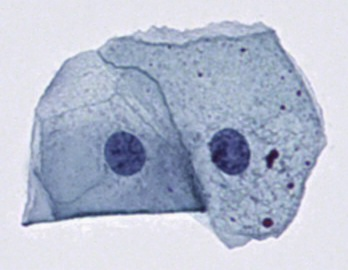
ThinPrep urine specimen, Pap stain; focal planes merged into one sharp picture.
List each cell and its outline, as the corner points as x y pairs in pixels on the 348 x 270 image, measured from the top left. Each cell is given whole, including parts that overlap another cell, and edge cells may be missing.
Superficial squamous epithelial cell at [112 37 97 51 97 57 114 73 114 83 118 92 153 131 155 141 150 150 150 171 169 190 177 207 202 218 209 230 214 231 219 240 231 249 238 249 250 241 274 239 285 232 298 213 306 191 306 181 326 147 328 137 322 109 314 97 314 91 295 61 281 46 275 31 260 21 250 25 238 21 218 21 196 29 152 27 131 35]
Superficial squamous epithelial cell at [68 59 36 105 28 168 28 195 22 223 37 225 78 217 130 213 192 213 202 217 206 213 206 196 194 174 190 152 177 133 165 95 155 79 140 69 114 66 97 51 85 51]
In this view: 2 superficial squamous cells.